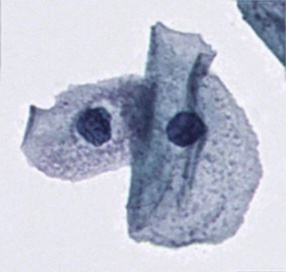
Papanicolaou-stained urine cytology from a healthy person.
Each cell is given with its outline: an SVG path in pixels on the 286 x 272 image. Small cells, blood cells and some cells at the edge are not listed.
- d="M152 86L141 76L127 74L93 84L73 86L61 93L51 108L32 107L21 145L24 156L43 174L72 182L143 163L151 153L155 141V92Z": superficial squamous cell
- d="M155 22L151 30L145 77L129 115L131 190L127 200L128 232L135 242H147L173 250L189 244L221 243L240 228L249 202L263 176L257 153V136L245 112L233 100L220 78L211 72L216 50L199 34L175 31L161 22Z": superficial squamous cell
In this view: 2 superficial squamous cells.